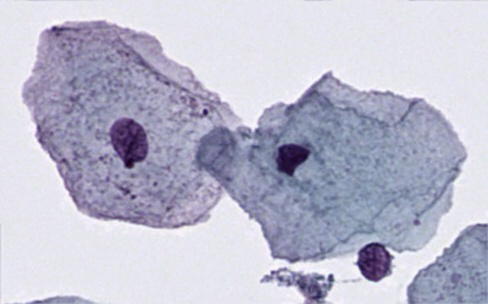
ThinPrep urine specimen, Pap stain; focal planes merged into one sharp picture.
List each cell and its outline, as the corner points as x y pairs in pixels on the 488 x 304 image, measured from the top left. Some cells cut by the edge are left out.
Superficial squamous cell at [43 31 38 38 34 70 23 86 22 98 36 123 37 141 56 163 64 185 79 210 99 220 121 220 152 228 185 228 209 219 219 199 239 176 244 156 254 142 253 133 241 124 233 110 213 91 202 85 188 68 170 60 152 35 121 28 111 22 66 22]
Superficial squamous cell at [196 151 198 164 210 172 260 225 270 254 286 262 319 262 345 257 371 240 381 242 394 252 416 252 431 241 438 230 439 222 452 208 452 186 462 172 466 150 454 128 428 103 392 92 360 92 330 74 319 78 296 103 272 104 264 110 254 130 248 130 240 124 222 128 208 134]
Superficial squamous cell at [487 226 472 224 464 229 432 264 414 276 406 292 407 301 413 303]
Cells identified: 3 superficial squamous cells.